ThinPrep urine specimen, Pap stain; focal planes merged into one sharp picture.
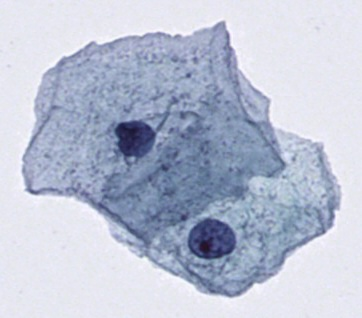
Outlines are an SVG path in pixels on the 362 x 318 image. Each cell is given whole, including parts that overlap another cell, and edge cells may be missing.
Superficial squamous cell at d="M269 97L259 92L241 75L229 31L224 23L191 35H169L155 31L137 37H121L104 45L90 43L75 54L62 58L43 75L35 101V129L23 158L25 188L33 195L73 197L91 205L111 223L123 226L139 238L153 239L167 227L195 219L215 201L235 199L243 193L249 179L273 177L280 173L283 162L275 141L276 132L269 121Z"
Superficial squamous cell at d="M207 117L181 135L164 142L151 162L110 192L104 202L103 213L109 220L111 235L132 252L147 258L167 273L189 282L202 293L219 297H241L255 284L264 283L279 273L289 255L333 227L335 213L341 201V189L320 142L309 141L293 133L276 131L268 125L241 117Z"
Cells identified: 2 superficial squamous cells.